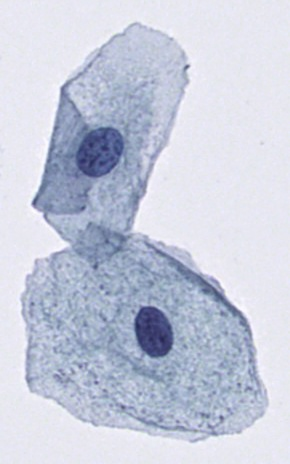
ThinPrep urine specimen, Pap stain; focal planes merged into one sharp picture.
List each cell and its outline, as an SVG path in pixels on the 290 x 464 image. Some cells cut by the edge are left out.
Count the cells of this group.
2 superficial squamous cells.
- d="M140 23L131 24L126 31L112 37L94 51L64 84L59 97V108L41 186L33 198V208L45 216L47 224L67 240L78 255L92 264L107 263L124 248L135 224L137 210L145 195L153 166L169 142L177 110L189 83V61L180 46L167 34Z": superficial squamous cell
- d="M36 260L21 295V312L27 329L25 379L27 387L35 395L53 399L75 418L93 426L139 430L152 436L177 438L187 442L238 434L266 412L269 398L259 376L257 352L246 317L226 298L215 278L201 272L183 249L155 241L145 234L91 226L82 232L69 248Z": superficial squamous cell